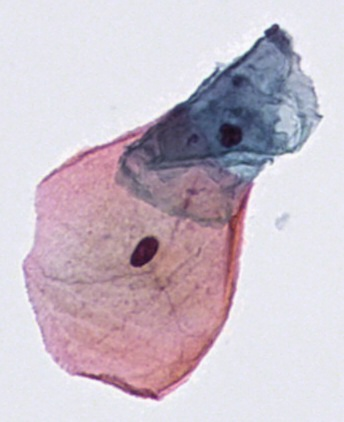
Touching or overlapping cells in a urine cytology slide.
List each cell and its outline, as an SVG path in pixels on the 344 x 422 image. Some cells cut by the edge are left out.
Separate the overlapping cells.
2 superficial squamous cells.
- d="M283 28L278 25L269 28L249 51L209 76L188 101L170 109L134 133L118 167V179L127 190L170 215L217 227L231 218L242 206L252 181L272 157L301 149L322 121V115L318 111V99L312 80L301 70L300 57L294 49V43Z": superficial squamous cell
- d="M193 102L101 144L75 150L46 174L34 199V246L22 264V276L32 307L33 320L44 346L57 365L68 373L88 376L126 394L177 391L189 381L216 346L237 297L236 283L246 239L247 205L255 186L250 181L232 174L213 155Z": superficial squamous cell